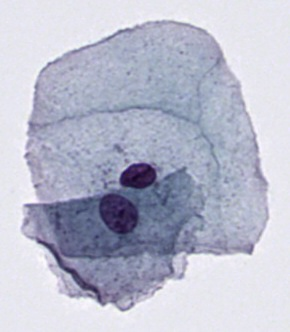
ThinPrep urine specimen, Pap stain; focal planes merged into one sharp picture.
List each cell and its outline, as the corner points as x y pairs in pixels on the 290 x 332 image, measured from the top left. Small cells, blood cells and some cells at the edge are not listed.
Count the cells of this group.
Cells identified: 2 superficial squamous cells.
- [201 28 174 20 145 22 115 32 100 42 72 50 39 72 35 82 33 108 27 124 25 160 39 202 25 211 31 207 39 209 47 220 49 244 67 256 103 258 136 252 157 252 167 256 249 254 254 250 269 220 267 181 261 170 259 149 253 125 245 110 241 87 229 70 215 38]: superficial squamous epithelial cell
- [148 127 119 132 108 141 103 149 103 158 110 167 111 178 101 192 61 202 35 202 27 204 23 209 22 233 46 249 49 266 59 280 59 290 67 296 91 298 100 304 109 304 127 312 135 304 154 295 167 281 177 280 185 275 187 252 181 246 181 236 192 223 200 219 203 201 201 187 183 161 184 144 155 128]: superficial squamous epithelial cell